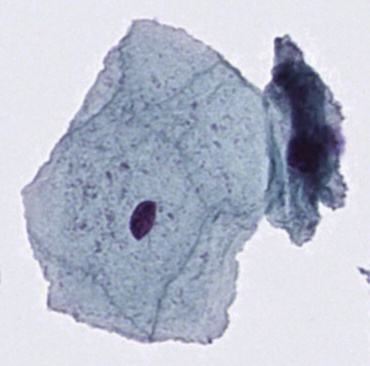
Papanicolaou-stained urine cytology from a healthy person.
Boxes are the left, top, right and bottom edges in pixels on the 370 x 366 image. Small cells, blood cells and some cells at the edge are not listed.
- left=264, top=35, right=347, bottom=245: superficial squamous cell
- left=21, top=19, right=283, bottom=345: superficial squamous cell
Cells identified: 2 superficial squamous cells.